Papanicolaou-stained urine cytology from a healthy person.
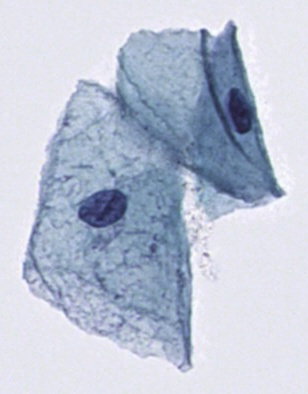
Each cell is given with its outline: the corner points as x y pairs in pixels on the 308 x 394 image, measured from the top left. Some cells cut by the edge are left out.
- [136 31 118 52 114 89 120 120 129 134 161 152 170 165 190 171 202 183 203 188 211 194 200 206 203 215 208 219 216 219 228 212 224 201 230 201 236 209 260 207 280 198 284 191 277 183 270 164 264 131 257 116 235 25 230 22 218 35 212 35 204 29 166 29 162 33 145 29]: superficial squamous epithelial cell
- [84 79 76 85 75 93 60 115 58 128 46 145 46 162 40 175 38 209 22 263 23 279 34 295 60 310 85 332 110 338 138 356 168 359 186 373 192 369 192 271 190 248 182 217 185 184 180 150 163 135 155 119 145 108 126 100 102 84]: superficial squamous epithelial cell
In this view: 2 superficial squamous cells.